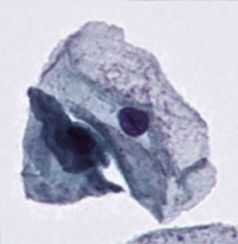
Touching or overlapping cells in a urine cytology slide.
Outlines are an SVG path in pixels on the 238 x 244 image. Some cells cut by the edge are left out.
- d="M89 22L56 45L43 67L37 86L51 96L62 111L89 128L85 143L89 156L99 162H108L113 158L136 200L159 223L169 224L180 213L200 203L217 182V170L209 156V128L201 116L173 90L151 52L131 46L122 29L114 24Z": superficial squamous cell
- d="M30 88L29 122L25 128L21 168L25 196L41 204H74L82 198L121 191L119 186L107 180L105 174L113 156L111 141L105 132L89 121L69 118L54 97L37 86Z": superficial squamous cell
In this view: 2 superficial squamous cells.